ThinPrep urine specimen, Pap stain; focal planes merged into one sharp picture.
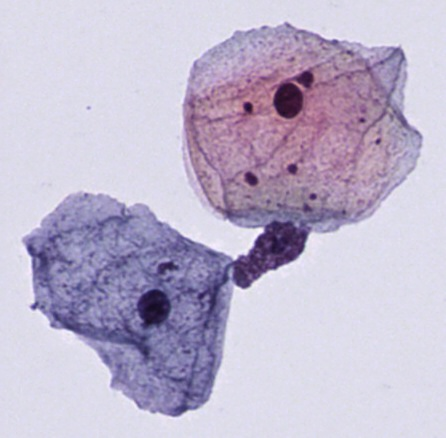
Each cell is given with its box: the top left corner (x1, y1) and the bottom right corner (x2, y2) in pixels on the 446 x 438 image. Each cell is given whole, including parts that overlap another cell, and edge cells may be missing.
Superficial squamous cell at x1=183, y1=23, x2=423, y2=233
Superficial squamous cell at x1=231, y1=219, x2=311, y2=287
Superficial squamous cell at x1=23, y1=191, x2=233, y2=415
Cells identified: 3 superficial squamous cells.